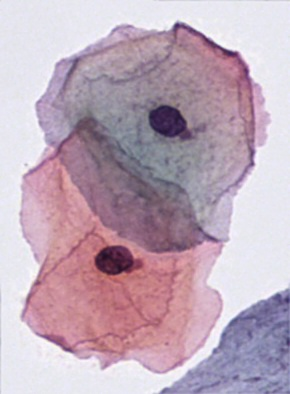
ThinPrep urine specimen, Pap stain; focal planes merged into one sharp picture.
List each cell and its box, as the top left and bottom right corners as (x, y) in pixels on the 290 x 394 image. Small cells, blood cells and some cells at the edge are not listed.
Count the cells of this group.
In this view: 2 superficial squamous cells.
- (35, 23), (271, 253): superficial squamous cell
- (19, 120), (225, 375): superficial squamous cell